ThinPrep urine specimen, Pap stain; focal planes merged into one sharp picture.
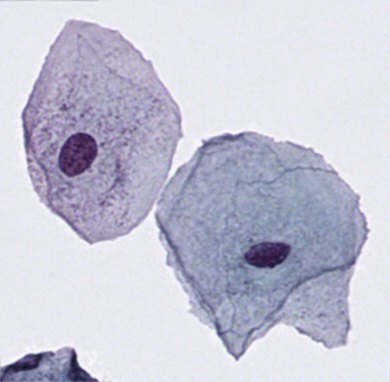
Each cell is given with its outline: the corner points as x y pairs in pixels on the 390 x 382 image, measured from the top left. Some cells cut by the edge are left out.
- [70 21 50 47 31 97 23 109 23 146 31 183 42 204 61 217 83 241 103 243 127 234 149 215 165 186 173 153 181 137 181 111 152 65 124 36 92 23]: superficial squamous epithelial cell
- [210 138 176 171 159 198 155 210 155 221 159 226 159 237 165 249 167 264 189 296 191 311 197 319 214 329 230 355 237 359 243 357 253 342 281 322 331 349 343 346 349 337 351 325 349 283 354 263 364 247 369 231 356 193 324 158 307 147 289 141 275 141 253 131]: superficial squamous epithelial cell
Cells identified: 2 superficial squamous cells.